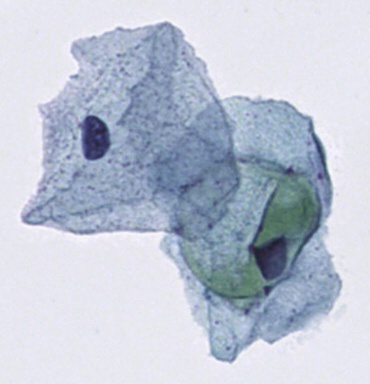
Urine cytology, liquid-based preparation, Papanicolaou stain.
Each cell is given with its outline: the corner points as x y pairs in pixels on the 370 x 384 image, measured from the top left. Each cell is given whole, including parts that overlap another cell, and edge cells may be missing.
Superficial squamous epithelial cell at [179 28 167 22 134 30 119 28 103 36 83 38 71 44 71 54 80 64 79 72 60 95 39 107 43 118 43 176 35 196 21 212 24 223 31 226 48 226 73 234 102 234 122 230 193 232 206 227 219 214 237 188 239 180 235 160 235 132 209 79 205 62 197 56]
Superficial squamous epithelial cell at [245 94 219 99 235 132 235 160 239 172 237 188 219 214 206 227 193 232 163 230 159 242 187 281 190 308 206 327 213 359 226 365 224 361 240 356 247 349 262 343 274 343 315 324 338 304 343 293 343 282 334 271 325 245 325 235 332 217 334 193 331 175 324 160 321 135 311 116 286 103]
In this view: 2 superficial squamous cells.